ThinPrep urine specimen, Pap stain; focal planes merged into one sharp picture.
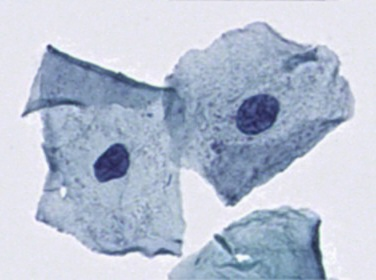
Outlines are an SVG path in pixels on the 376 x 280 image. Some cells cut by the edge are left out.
1. Superficial squamous epithelial cell: d="M266 22H254L224 33L209 48L186 53L178 60L164 90V118L172 143V155L180 166L203 177L216 190L218 197L230 206L241 201L252 189L266 184L284 172L326 134L353 117L356 109L347 80L338 72L340 62L330 48L306 46L287 40Z"
2. Superficial squamous epithelial cell: d="M48 47L26 106V113L38 112L40 114L42 148L50 169L36 210L37 220L64 234L77 237L98 254L122 256L138 252L149 258L165 254L181 255L184 252L182 238L186 221L182 209L180 167L184 152L194 137V120L186 98L172 85H165L163 88L151 86Z"
Cells identified: 2 superficial squamous cells.